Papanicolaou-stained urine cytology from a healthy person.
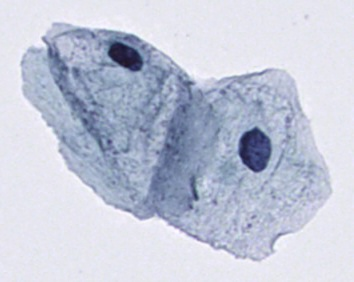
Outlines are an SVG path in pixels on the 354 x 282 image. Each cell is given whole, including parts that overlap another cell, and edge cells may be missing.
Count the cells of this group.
In this view: 2 superficial squamous cells.
- d="M53 24L44 34L42 43L23 55L21 89L54 131L65 165L107 204L129 211L144 221L157 215L167 221H174L193 205L197 195V183L207 173L217 153L218 119L203 97L199 85L164 53L134 35L111 29H89L67 23Z": superficial squamous cell
- d="M283 69H267L223 79H207L189 87L169 121L161 159L153 171L149 185V199L157 216L213 249L248 261L267 259L279 237L303 229L331 197L329 169L315 144L309 119L299 103L295 82Z": superficial squamous cell